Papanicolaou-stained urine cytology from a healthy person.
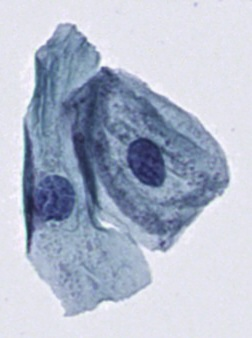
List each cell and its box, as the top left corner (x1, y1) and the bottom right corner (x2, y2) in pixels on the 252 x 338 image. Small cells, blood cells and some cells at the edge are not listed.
- x1=68, y1=67, x2=230, y2=251: superficial squamous cell
- x1=24, y1=23, x2=152, y2=315: superficial squamous cell
In this view: 2 superficial squamous cells.